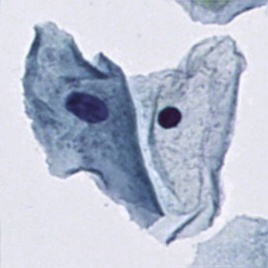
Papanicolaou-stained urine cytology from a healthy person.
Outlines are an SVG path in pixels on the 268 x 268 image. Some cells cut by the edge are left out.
1. Superficial squamous epithelial cell: d="M224 34L210 36L192 47L176 68L152 74H139L132 77L128 83V101L119 123L133 132L140 130L142 132L146 160L154 178V186L131 198L128 210L149 235L166 246L208 230L222 210V167L234 136L240 76L248 65L246 56L239 51L231 37Z"
2. Superficial squamous epithelial cell: d="M37 23L34 42L24 62L22 86L24 109L32 120V131L44 148L48 170L58 178L86 170L92 174L99 189L126 206L137 223L146 227L157 216L158 203L144 164L138 138V117L126 74L103 54L95 55L91 62L86 60L76 40L55 24Z"
Cells identified: 2 superficial squamous cells.